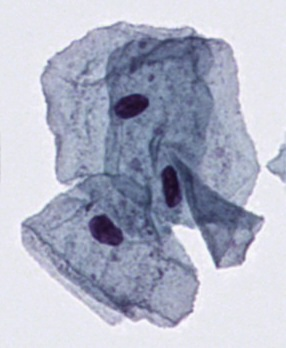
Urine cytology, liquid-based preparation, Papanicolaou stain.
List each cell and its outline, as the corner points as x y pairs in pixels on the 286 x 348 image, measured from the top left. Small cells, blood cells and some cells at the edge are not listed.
- [204 36 130 38 106 57 106 92 110 118 101 160 108 181 146 215 168 224 180 222 194 175 207 150 215 111 215 99 206 84 213 65 210 43]: superficial squamous cell
- [49 60 41 73 41 89 47 106 47 124 55 138 55 176 62 185 75 186 88 199 120 219 144 212 163 222 184 226 201 226 210 220 224 218 241 210 246 204 259 166 239 113 237 66 233 51 227 42 200 36 189 26 155 28 145 24 119 22 94 29]: superficial squamous cell
- [171 154 179 169 192 217 199 228 212 267 220 272 238 269 246 261 266 220 243 209 215 190 189 163]: superficial squamous cell
- [21 224 21 240 26 251 52 278 87 304 107 324 117 326 124 320 147 320 160 328 175 328 193 311 199 292 197 268 172 231 170 223 155 210 151 192 137 178 108 173 87 177 51 200 44 209]: superficial squamous cell
4 superficial squamous cells.